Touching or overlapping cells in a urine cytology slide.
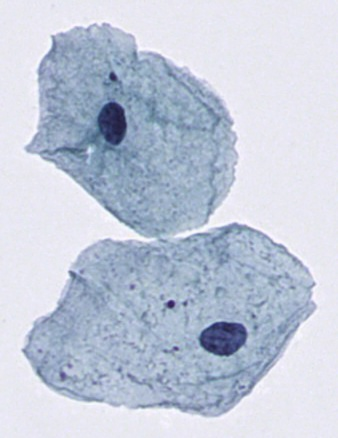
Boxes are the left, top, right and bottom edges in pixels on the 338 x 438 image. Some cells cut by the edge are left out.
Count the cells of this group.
Cells identified: 2 superficial squamous cells.
Superficial squamous cell at left=27, top=23, right=237, bottom=239
Superficial squamous cell at left=23, top=223, right=315, bottom=417